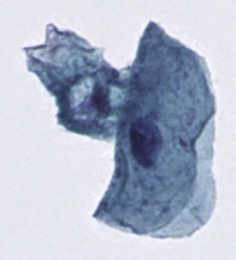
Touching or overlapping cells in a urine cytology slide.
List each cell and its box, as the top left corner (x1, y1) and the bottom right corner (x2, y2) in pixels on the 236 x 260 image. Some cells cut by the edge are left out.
Superficial squamous cell at x1=24, y1=25, x2=154, y2=142
Superficial squamous cell at x1=94, y1=22, x2=216, y2=238
Cells identified: 2 superficial squamous cells.